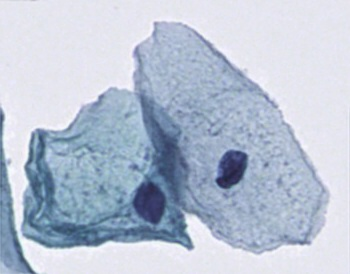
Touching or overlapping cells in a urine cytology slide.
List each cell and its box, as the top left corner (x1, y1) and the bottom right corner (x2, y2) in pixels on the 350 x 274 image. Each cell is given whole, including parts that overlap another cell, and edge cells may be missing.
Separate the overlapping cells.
Cells identified: 2 superficial squamous cells.
- x1=133, y1=21, x2=329, y2=253: superficial squamous cell
- x1=21, y1=87, x2=193, y2=249: superficial squamous cell